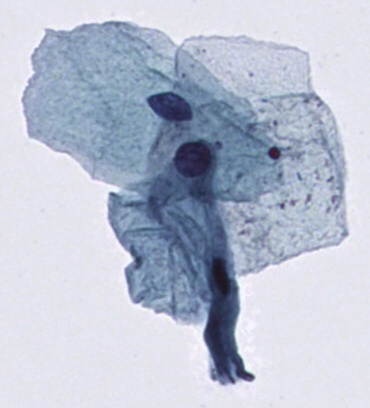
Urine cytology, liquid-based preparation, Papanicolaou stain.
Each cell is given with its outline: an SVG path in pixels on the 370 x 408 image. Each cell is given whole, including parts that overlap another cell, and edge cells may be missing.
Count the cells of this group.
Cells identified: 3 superficial squamous cells.
- d="M43 37L31 58L34 75L23 92L27 130L33 139L73 157L95 180L121 188H146L161 200L249 198L261 192L269 183L275 170L271 142L266 131L257 124L251 108L227 92L200 61L184 49L176 47L162 31L137 26L124 20H109L103 24H83L68 32L51 30Z": superficial squamous epithelial cell
- d="M185 41L175 51V78L171 87L155 94L151 99V106L161 119V127L149 157V178L138 189L145 192L158 211L196 238L209 259L211 272L217 282L227 277L254 274L269 264H279L299 254L337 246L349 235L345 204V150L334 114L311 86L309 56L295 46L263 42L246 36H197Z": superficial squamous epithelial cell
- d="M114 191L107 200V216L117 239L132 256L125 270L129 299L133 304L173 317L187 326L205 324L212 342L229 354L226 363H211L209 372L212 378L221 384L236 383L243 371L233 345V328L237 318V282L219 204L211 188L205 182L190 178L178 170L168 169L140 188Z": superficial squamous epithelial cell